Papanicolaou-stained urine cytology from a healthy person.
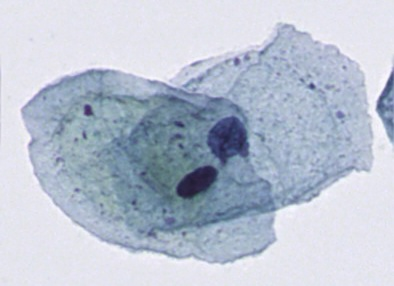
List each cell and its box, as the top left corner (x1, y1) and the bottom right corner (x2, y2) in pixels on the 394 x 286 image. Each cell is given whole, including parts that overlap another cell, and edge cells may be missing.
Superficial squamous epithelial cell at x1=119, y1=23, x2=373, y2=231
Superficial squamous epithelial cell at x1=21, y1=69, x2=277, y2=265
2 superficial squamous cells.